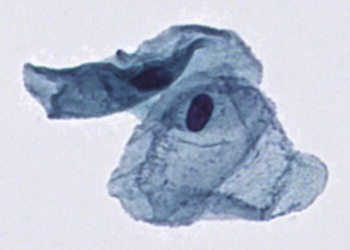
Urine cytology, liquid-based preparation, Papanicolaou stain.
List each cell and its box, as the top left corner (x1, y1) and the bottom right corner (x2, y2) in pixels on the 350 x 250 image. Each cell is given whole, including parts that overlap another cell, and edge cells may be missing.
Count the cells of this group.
In this view: 2 superficial squamous cells.
Superficial squamous cells: x1=23, y1=25, x2=263, y2=119; x1=107, y1=75, x2=329, y2=227